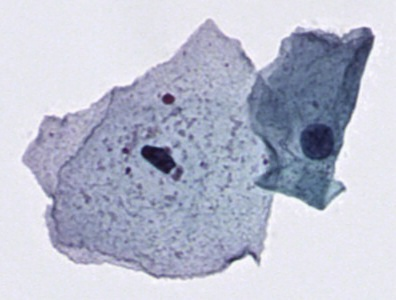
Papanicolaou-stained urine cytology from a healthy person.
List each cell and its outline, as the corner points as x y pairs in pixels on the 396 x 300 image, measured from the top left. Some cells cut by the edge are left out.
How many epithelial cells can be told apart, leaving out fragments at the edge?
In this view: 2 superficial squamous cells.
1. Superficial squamous cell: [368 26 354 28 339 36 324 30 297 28 280 42 276 60 261 70 248 96 248 116 253 130 268 151 268 163 258 176 258 183 264 190 298 198 317 210 326 208 343 190 344 186 334 177 338 154 342 150 344 130 356 108 368 54 374 45 374 34]
2. Superficial squamous cell: [210 17 206 16 173 56 147 67 133 80 109 89 66 115 45 115 23 152 22 161 32 177 46 189 44 222 52 244 60 255 84 266 109 262 143 271 154 278 174 277 180 281 217 275 242 255 259 255 263 259 268 218 277 195 289 143 289 120 276 91 253 63 247 47 238 40 228 38]